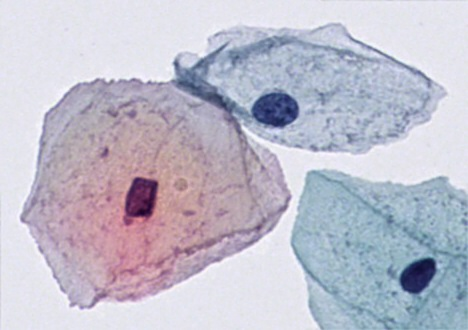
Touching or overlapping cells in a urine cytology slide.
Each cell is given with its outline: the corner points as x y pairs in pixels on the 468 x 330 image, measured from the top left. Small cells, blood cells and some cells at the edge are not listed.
- [446 93 443 86 434 83 422 71 356 41 340 23 328 23 307 31 272 27 231 27 209 38 207 56 180 53 174 59 174 78 181 89 216 104 268 143 310 151 366 153 377 145 401 141 412 128 431 120]: superficial squamous cell
- [44 115 38 146 36 178 20 218 36 240 59 287 71 305 78 309 90 309 102 301 132 303 162 293 206 266 256 243 278 225 292 199 279 160 268 147 256 143 246 135 229 102 214 91 195 89 179 81 144 83 136 79 97 79 74 85]: superficial squamous cell
In this view: 2 superficial squamous cells.